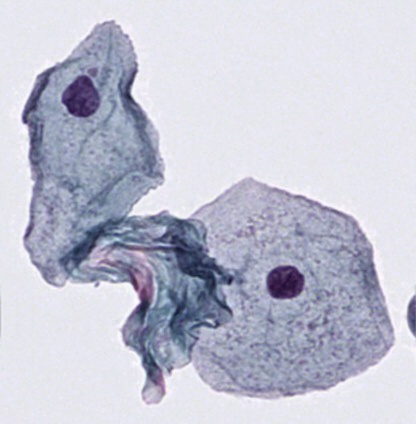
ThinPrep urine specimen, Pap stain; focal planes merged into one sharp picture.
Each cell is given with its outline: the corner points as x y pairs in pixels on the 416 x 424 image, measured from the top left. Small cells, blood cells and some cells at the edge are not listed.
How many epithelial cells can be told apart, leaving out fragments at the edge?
In this view: 2 superficial squamous cells.
- [114 20 100 22 69 57 36 77 22 112 22 120 30 134 30 170 34 180 30 218 22 244 32 264 47 283 58 288 67 283 79 263 96 244 108 236 115 223 127 215 146 192 159 187 164 181 164 164 158 152 156 128 130 94 138 72 133 44]: superficial squamous epithelial cell
- [194 214 190 220 192 242 182 257 182 264 186 271 199 281 200 287 176 316 174 327 176 334 186 345 198 376 209 387 224 394 277 400 327 390 342 380 366 371 384 358 394 343 394 326 379 284 374 251 362 228 350 215 253 178 239 181]: superficial squamous epithelial cell